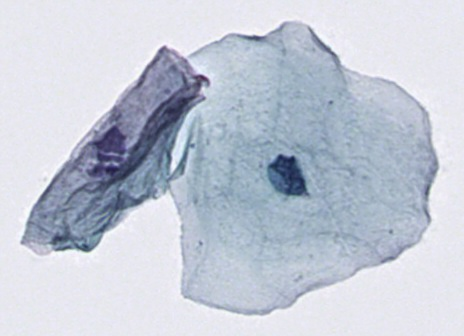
Touching or overlapping cells in a urine cytology slide.
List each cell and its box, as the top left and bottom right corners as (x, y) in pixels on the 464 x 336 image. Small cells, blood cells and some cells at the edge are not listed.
- (22, 46), (208, 256): superficial squamous cell
- (152, 20), (438, 316): superficial squamous cell
Cells identified: 2 superficial squamous cells.